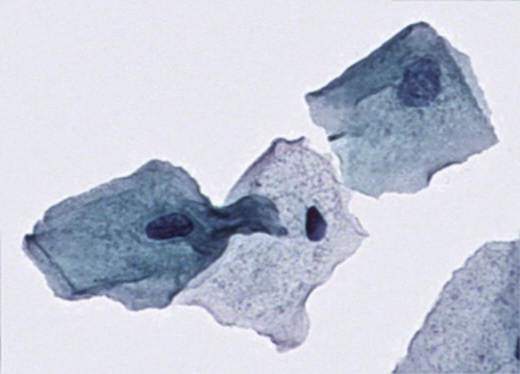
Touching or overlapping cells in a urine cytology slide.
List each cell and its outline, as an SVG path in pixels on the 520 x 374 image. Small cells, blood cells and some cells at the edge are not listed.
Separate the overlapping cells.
Cells identified: 3 superficial squamous cells.
Superficial squamous epithelial cell at d="M426 23L407 26L372 55L358 61L324 88L306 94L305 100L312 121L325 130L328 145L340 163L342 181L346 187L362 194L378 197L384 193H415L428 187L432 175L440 169L458 165L498 141L491 125L490 109L473 73L470 59L455 50Z"
Superficial squamous epithelial cell at d="M278 210L270 200L260 195H247L230 201L228 205L215 207L189 172L167 161H150L127 177L113 179L50 207L34 231L23 238L22 249L43 273L55 295L64 301L106 295L133 311L164 309L172 304L196 277L210 269L223 256L232 237L277 233L280 227Z"
Superficial squamous epithelial cell at d="M279 137L244 171L231 189L224 206L210 205L201 212L198 223L190 233L187 253L178 266V286L172 299L180 305L206 310L224 327L252 329L273 342L278 350L292 351L301 346L308 337L310 318L306 301L309 294L327 282L335 268L359 248L366 238V227L350 213L348 189L341 184L332 159L312 149L304 139Z"